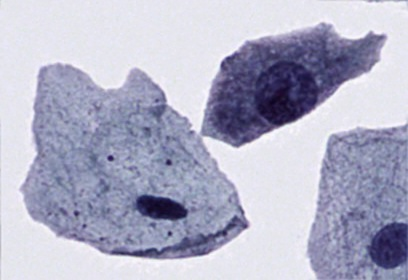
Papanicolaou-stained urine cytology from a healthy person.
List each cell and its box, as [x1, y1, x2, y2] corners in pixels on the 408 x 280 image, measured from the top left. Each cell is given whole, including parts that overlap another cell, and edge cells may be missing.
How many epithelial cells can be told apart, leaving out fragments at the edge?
Cells identified: 2 superficial squamous cells.
- [202, 22, 386, 146]: superficial squamous cell
- [22, 64, 250, 260]: superficial squamous cell